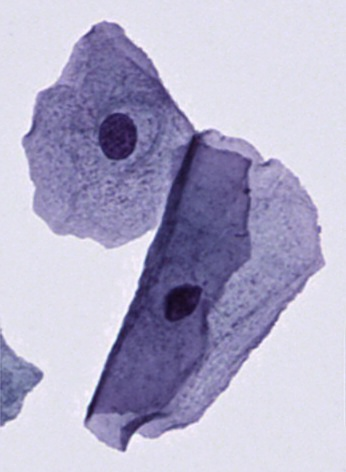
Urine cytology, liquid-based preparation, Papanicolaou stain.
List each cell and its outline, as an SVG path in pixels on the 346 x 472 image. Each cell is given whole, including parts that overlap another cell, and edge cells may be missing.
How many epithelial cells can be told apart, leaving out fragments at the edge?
In this view: 2 superficial squamous cells.
Superficial squamous epithelial cell at d="M102 22L77 40L58 81L36 97L33 128L23 138V149L27 154L29 173L35 186L33 210L57 234L91 238L109 248H118L159 224L189 174L199 150V142L189 118L182 113L162 84L149 56L128 39L122 27L114 22Z"
Superficial squamous epithelial cell at d="M219 130H207L197 134L182 156L166 210L147 252L137 294L109 352L98 388L87 410L85 424L101 442L117 450H125L129 438L134 434L145 438H157L165 432L189 426L199 420L212 401L229 386L235 372L242 367L252 350L271 332L281 312L302 291L310 277L325 266L317 208L299 180L280 161L261 159L251 144L245 140L225 137Z"